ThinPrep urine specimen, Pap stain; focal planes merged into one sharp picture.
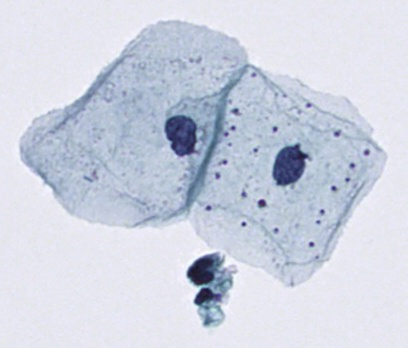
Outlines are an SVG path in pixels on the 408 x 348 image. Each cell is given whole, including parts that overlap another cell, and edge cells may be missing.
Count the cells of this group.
In this view: 2 superficial squamous cells.
Superficial squamous epithelial cell at d="M238 41L204 26L180 20L152 24L140 32L122 54L103 70L81 99L33 121L20 141L22 161L50 186L66 210L82 220L124 228H163L187 219L203 190L213 156L224 139L230 94L250 65L245 50Z"
Superficial squamous epithelial cell at d="M248 64L232 78L220 96L218 134L204 166L199 169L194 180L190 222L201 239L213 248H220L242 264L270 272L286 286H298L329 260L345 224L381 176L386 163V152L373 139L369 123L346 98L316 92L295 78L268 74Z"